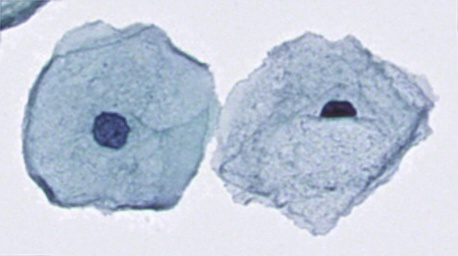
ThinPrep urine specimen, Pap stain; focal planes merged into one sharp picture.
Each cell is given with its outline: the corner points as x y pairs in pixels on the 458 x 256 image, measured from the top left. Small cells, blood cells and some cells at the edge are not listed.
Superficial squamous epithelial cell at [69 31 58 42 52 58 29 92 23 120 23 158 27 173 50 203 60 208 91 206 105 214 123 210 172 209 199 170 205 156 206 144 219 124 221 105 215 93 215 81 210 68 176 47 164 31 153 24 136 22 117 30 108 23 97 20]
Superficial squamous epithelial cell at [307 32 269 51 265 62 254 73 233 86 217 118 217 146 211 158 211 166 235 203 244 206 263 204 275 208 297 227 310 234 323 236 332 231 343 216 359 206 375 188 389 180 407 151 431 134 429 114 435 106 435 95 425 76 411 74 375 57 355 36 329 42 319 34]
Cells identified: 2 superficial squamous cells.